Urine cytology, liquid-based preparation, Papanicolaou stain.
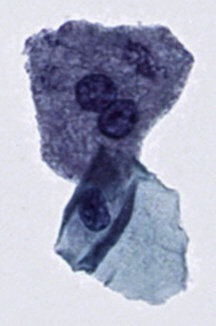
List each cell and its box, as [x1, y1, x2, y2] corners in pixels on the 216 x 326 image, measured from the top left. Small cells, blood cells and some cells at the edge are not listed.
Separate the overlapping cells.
In this view: 2 superficial squamous cells.
Superficial squamous epithelial cell at [24, 19, 194, 189]
Superficial squamous epithelial cell at [54, 143, 190, 305]